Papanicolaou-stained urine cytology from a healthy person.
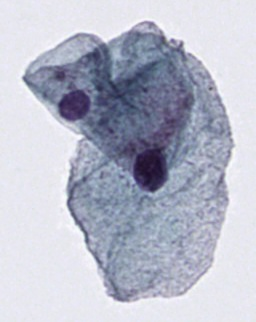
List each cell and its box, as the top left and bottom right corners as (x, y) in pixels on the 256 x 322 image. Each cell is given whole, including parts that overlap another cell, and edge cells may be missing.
1. Superficial squamous cell: (24, 21), (192, 167)
2. Superficial squamous cell: (66, 43), (234, 303)
In this view: 2 superficial squamous cells.